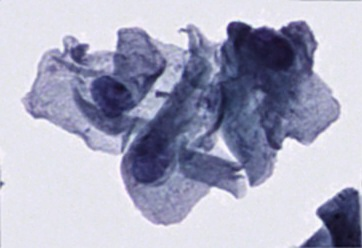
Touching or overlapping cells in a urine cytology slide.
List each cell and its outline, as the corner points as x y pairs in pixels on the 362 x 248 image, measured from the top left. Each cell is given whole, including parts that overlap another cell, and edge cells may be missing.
1. Superficial squamous epithelial cell: [147 29 121 27 116 33 114 69 94 78 90 83 93 108 105 124 133 113 155 91 168 70 167 60 158 51 154 37]
2. Superficial squamous epithelial cell: [235 19 221 40 218 60 227 80 251 93 252 117 257 129 270 146 280 152 283 143 309 144 339 120 343 108 315 72 313 56 316 39 313 30 296 20 269 30 253 30]
3. Superficial squamous epithelial cell: [63 40 42 59 34 81 22 100 25 113 33 118 50 121 65 132 81 137 97 154 106 156 122 153 139 128 146 101 124 118 112 120 109 124 102 122 91 102 90 83 94 78 114 69 116 55 92 52 74 41]
Cells identified: 3 superficial squamous cells.